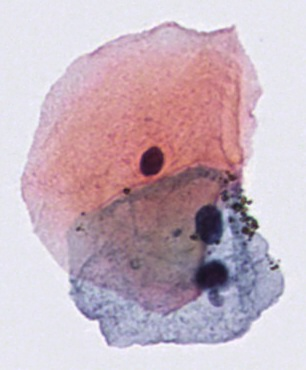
ThinPrep urine specimen, Pap stain; focal planes merged into one sharp picture.
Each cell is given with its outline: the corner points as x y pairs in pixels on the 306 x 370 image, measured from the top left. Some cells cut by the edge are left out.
Superficial squamous cell at [167 21 148 31 118 37 87 55 77 57 63 77 50 88 41 105 39 124 21 175 21 197 28 207 36 235 71 277 85 279 138 299 162 297 181 301 196 290 197 267 205 255 205 248 217 232 217 226 209 215 227 191 241 186 241 170 253 153 251 139 257 127 253 109 262 95 262 88 255 67 240 45 234 27 223 27 215 31 193 31]
Superficial squamous cell at [240 174 213 167 183 169 159 178 131 197 117 199 97 209 78 225 71 237 69 297 79 311 97 323 107 345 125 349 131 345 215 345 236 341 248 332 267 307 281 297 285 291 283 271 276 259 270 256 269 245 249 211 247 197 241 189]
Cells identified: 2 superficial squamous cells.